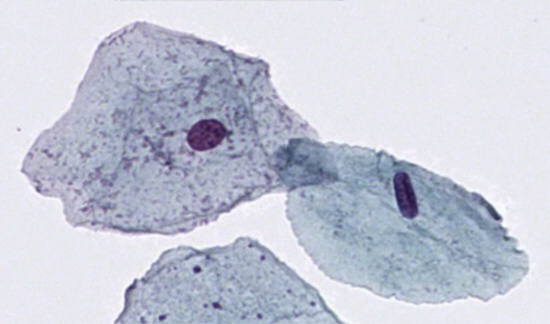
Urine cytology, liquid-based preparation, Papanicolaou stain.
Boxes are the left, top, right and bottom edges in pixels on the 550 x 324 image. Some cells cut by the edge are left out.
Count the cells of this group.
In this view: 2 superficial squamous cells.
Superficial squamous cells: left=21, top=22, right=333, bottom=234; left=275, top=138, right=529, bottom=304